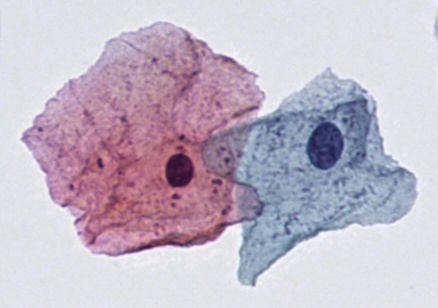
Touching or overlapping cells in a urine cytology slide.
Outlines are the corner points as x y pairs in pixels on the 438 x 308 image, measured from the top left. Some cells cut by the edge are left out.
1. Superficial squamous cell: [174 24 159 22 134 32 125 32 109 40 98 61 47 101 33 126 21 138 47 177 50 198 73 216 75 231 88 251 95 254 122 256 161 246 210 244 229 227 249 222 264 210 262 193 253 185 240 180 237 177 237 170 249 148 265 94 259 89 255 74 228 56 214 53 203 40 191 36]
2. Superficial squamous cell: [357 82 340 78 330 70 323 70 304 89 284 99 275 112 228 128 212 137 204 146 205 161 213 170 233 180 237 208 245 223 237 280 243 285 253 286 269 266 291 248 319 232 339 230 351 224 389 224 403 218 417 198 417 178 413 172 401 168 384 149 375 101]
2 superficial squamous cells.